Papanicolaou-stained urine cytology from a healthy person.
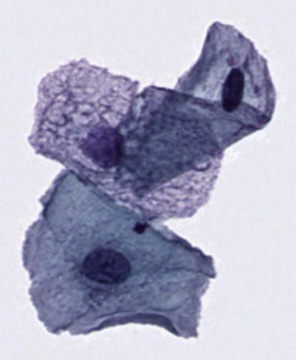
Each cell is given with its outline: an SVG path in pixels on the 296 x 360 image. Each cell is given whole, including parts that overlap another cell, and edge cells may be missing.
- d="M242 32L222 22L211 25L206 32L202 54L194 66L179 79L177 87L174 90L165 91L158 99L153 96L145 98L142 110L128 122L124 130V169L127 173L152 180L169 177L194 164L220 159L230 144L265 127L274 112L278 95L271 81L268 65Z": superficial squamous epithelial cell
- d="M42 79L34 109V126L28 138L30 146L36 151L65 165L85 186L105 201L147 222H163L168 218L192 216L208 202L220 170L222 146L213 132L208 114L198 100L162 86L140 90L134 79L110 73L86 60H74L64 64Z": superficial squamous epithelial cell
- d="M58 174L42 196L41 216L27 230L22 245V262L32 278L30 299L45 327L54 334H88L120 324H156L178 336L194 338L200 324L202 295L216 275L214 260L158 222L121 205L82 175L70 170Z": superficial squamous epithelial cell
Cells identified: 3 superficial squamous cells.